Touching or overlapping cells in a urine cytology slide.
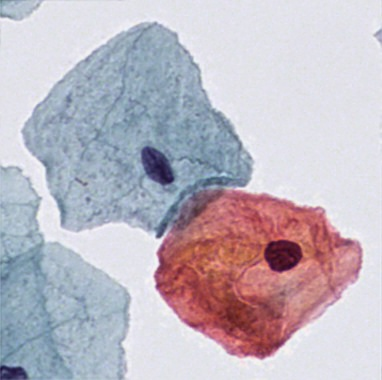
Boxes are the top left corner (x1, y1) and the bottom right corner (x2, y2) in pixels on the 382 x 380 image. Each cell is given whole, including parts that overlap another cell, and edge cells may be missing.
- x1=22, y1=22, x2=253, y2=236: superficial squamous cell
- x1=153, y1=182, x2=363, y2=360: superficial squamous cell
In this view: 2 superficial squamous cells.